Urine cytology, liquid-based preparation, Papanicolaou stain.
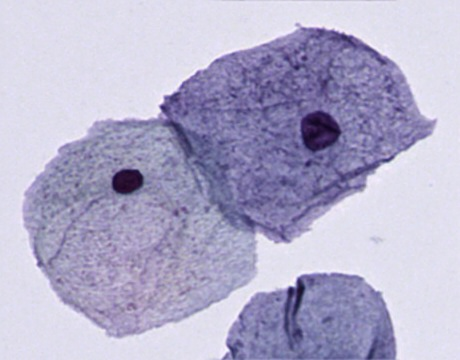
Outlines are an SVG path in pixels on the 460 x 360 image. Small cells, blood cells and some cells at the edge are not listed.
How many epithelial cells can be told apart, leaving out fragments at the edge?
In this view: 2 superficial squamous cells.
Superficial squamous epithelial cell at d="M350 34L322 28H300L288 36L256 48L222 56L164 98L161 108L163 121L170 126L174 138L189 161L205 178L208 194L215 206L235 226L252 230L274 242H292L304 234L334 204L346 196L362 191L368 176L384 162L392 160L396 154L434 132L436 123L432 118H426L418 112L414 96L399 67Z"
Superficial squamous epithelial cell at d="M166 116L150 120H98L90 126L84 137L69 142L56 152L24 196L22 215L34 258L48 278L52 290L66 306L84 314L114 338L135 336L151 328L184 320L226 297L236 288L246 286L256 275V230L239 200L223 150L213 140L195 136Z"